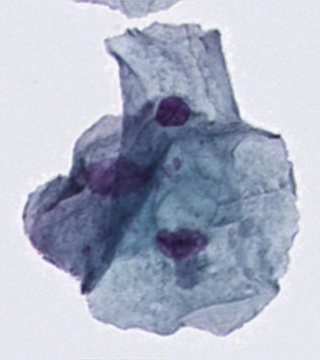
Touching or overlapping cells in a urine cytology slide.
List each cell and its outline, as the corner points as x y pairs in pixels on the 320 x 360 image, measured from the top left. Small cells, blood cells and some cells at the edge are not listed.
- [217 31 204 31 195 24 152 23 144 30 137 31 127 27 121 36 104 38 107 50 120 73 122 121 115 155 110 229 105 258 107 262 138 261 157 257 182 247 207 228 224 227 242 218 242 190 234 171 232 155 248 125 236 104]: superficial squamous cell
- [150 120 129 122 113 114 102 116 78 138 72 156 71 172 67 176 56 176 35 189 26 201 22 216 25 234 44 260 74 275 86 294 105 274 116 257 120 244 137 219 144 214 160 185 162 160 168 142 164 133]: superficial squamous cell
- [151 97 138 107 126 122 115 158 111 219 91 245 86 257 85 283 92 309 99 317 128 332 172 335 179 330 196 328 215 334 234 334 254 320 280 292 280 281 290 268 291 250 299 235 294 168 289 161 289 150 281 134 276 130 238 122 218 122 189 106 178 103 161 105]: superficial squamous cell
Cells identified: 3 superficial squamous cells.